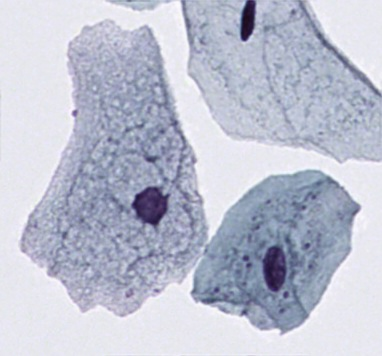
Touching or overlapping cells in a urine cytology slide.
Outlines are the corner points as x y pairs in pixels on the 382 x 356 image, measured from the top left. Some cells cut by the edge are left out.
1. Superficial squamous cell: [185 2 183 13 189 42 187 73 197 82 218 125 231 138 313 150 338 162 376 162 381 158 381 96 370 79 327 39 311 6 305 0]
2. Superficial squamous cell: [107 20 83 29 67 49 67 66 73 78 74 128 49 187 28 218 19 247 49 276 63 282 81 310 103 306 117 316 129 316 139 310 147 298 159 294 175 282 181 282 191 272 205 247 209 229 203 200 197 187 196 154 183 134 157 39 147 26 129 32]
3. Superficial squamous cell: [359 204 342 185 319 170 277 174 261 181 234 203 220 222 195 270 191 292 194 301 211 305 225 314 244 316 259 330 289 332 307 320 327 290 334 272 350 255 351 230]
Cells identified: 3 superficial squamous cells.